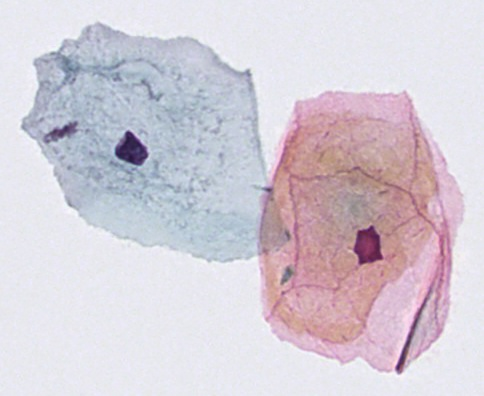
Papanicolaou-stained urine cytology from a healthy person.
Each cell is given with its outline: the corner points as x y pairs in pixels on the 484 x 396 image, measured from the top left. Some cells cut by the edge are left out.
Superficial squamous cell at [36 58 34 67 38 76 38 91 34 107 24 118 22 128 40 144 44 156 54 169 54 176 68 204 85 221 110 230 114 236 124 240 136 241 143 246 166 246 214 262 231 262 260 256 269 250 275 250 288 240 290 220 274 188 262 150 258 130 258 102 254 80 248 71 234 70 214 52 192 38 182 36 159 40 130 36 112 30 100 22 86 27 78 40 64 42 57 51]
Superficial squamous cell at [330 90 314 98 304 98 295 104 281 138 276 166 261 198 258 264 262 282 262 312 275 336 292 346 336 362 346 363 360 358 380 372 399 373 423 355 446 327 450 315 454 245 459 226 464 219 464 197 446 166 445 158 420 122 414 102 408 93 370 94]
2 superficial squamous cells.